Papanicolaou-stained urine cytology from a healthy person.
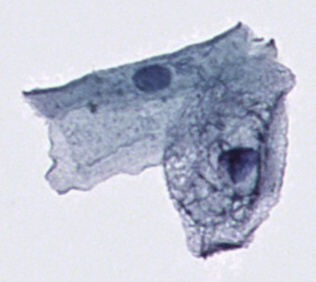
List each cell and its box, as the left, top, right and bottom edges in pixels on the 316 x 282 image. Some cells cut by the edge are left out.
Superficial squamous epithelial cell at left=21, top=23, right=294, bottom=193
Superficial squamous epithelial cell at left=162, top=53, right=296, bottom=259
Cells identified: 2 superficial squamous cells.